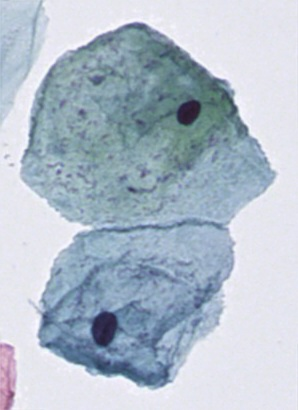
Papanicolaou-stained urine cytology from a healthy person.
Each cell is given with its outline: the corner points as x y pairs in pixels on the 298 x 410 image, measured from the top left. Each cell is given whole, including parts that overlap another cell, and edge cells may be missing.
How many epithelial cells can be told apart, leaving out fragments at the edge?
In this view: 2 superficial squamous cells.
- [63 53 53 63 35 95 29 117 29 145 21 161 21 177 34 192 39 193 65 218 98 229 120 231 148 225 181 227 196 223 224 227 240 208 261 195 276 179 277 175 263 149 249 135 237 111 230 84 209 74 184 50 147 24 137 21 101 34 79 49]: superficial squamous cell
- [231 235 225 227 206 221 185 221 171 227 91 229 81 232 55 257 49 281 39 300 41 325 37 333 38 343 67 362 84 367 92 375 122 375 147 389 165 386 175 379 191 349 205 339 220 321 225 305 223 285 235 263]: superficial squamous cell